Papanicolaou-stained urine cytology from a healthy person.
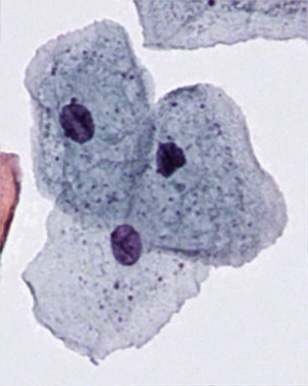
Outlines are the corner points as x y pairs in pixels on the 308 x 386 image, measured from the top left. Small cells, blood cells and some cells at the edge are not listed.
1. Superficial squamous cell: [103 20 62 34 43 44 32 57 25 72 24 85 28 89 32 111 30 141 34 176 45 198 54 201 60 210 82 224 113 229 118 225 132 224 140 197 154 171 154 83 150 73 138 61 125 29 113 21]
2. Superficial squamous cell: [58 203 86 225 110 227 111 235 118 243 138 243 146 249 168 253 181 259 200 261 208 267 240 267 280 237 288 221 285 200 276 181 262 168 254 154 244 113 224 90 209 83 176 88 157 100 132 153 120 162 101 167 68 189 65 199]
3. Superficial squamous cell: [143 151 120 163 92 167 84 171 60 193 56 206 46 219 48 238 33 262 22 272 22 279 34 299 32 311 36 321 56 335 67 348 86 355 95 363 100 363 113 351 145 346 190 297 199 294 203 281 214 266 187 220 185 202 172 172 158 165]
3 superficial squamous cells.